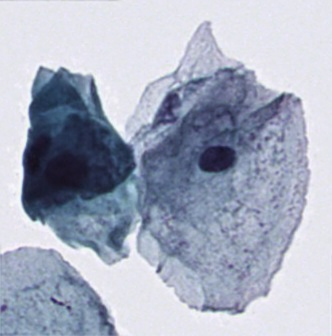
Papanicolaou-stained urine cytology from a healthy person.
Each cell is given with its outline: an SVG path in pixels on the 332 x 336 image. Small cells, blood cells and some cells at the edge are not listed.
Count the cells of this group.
In this view: 3 superficial squamous cells.
1. Superficial squamous cell: d="M201 18L184 41L169 69L138 97L128 111L120 148V169L127 180L153 199L184 208L235 209L238 207L233 205L236 131L253 80L242 62L221 52L213 43L210 25Z"
2. Superficial squamous cell: d="M42 68L32 86L28 144L24 150V212L32 219L50 226L66 244L76 248H92L106 264H118L130 255L128 239L138 223L142 207V186L134 175L136 156L105 116L93 77L64 68Z"
3. Superficial squamous cell: d="M225 70L200 90L183 119L141 153L138 178L142 225L136 244L138 252L154 267L158 276L192 309L242 314L251 301L270 292L272 278L279 270L304 216L310 186V166L304 106L299 98L290 92H274L260 86L255 77L246 71Z"